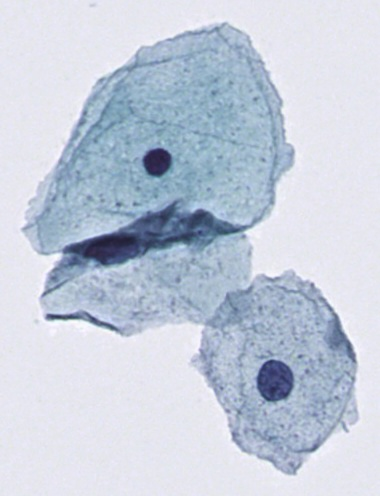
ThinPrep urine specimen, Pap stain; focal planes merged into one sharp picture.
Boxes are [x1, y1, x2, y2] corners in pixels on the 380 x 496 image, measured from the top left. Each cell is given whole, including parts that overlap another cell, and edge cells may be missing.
1. Superficial squamous cell: [24, 23, 296, 268]
2. Superficial squamous cell: [40, 206, 254, 336]
3. Superficial squamous cell: [192, 270, 358, 474]
3 superficial squamous cells.